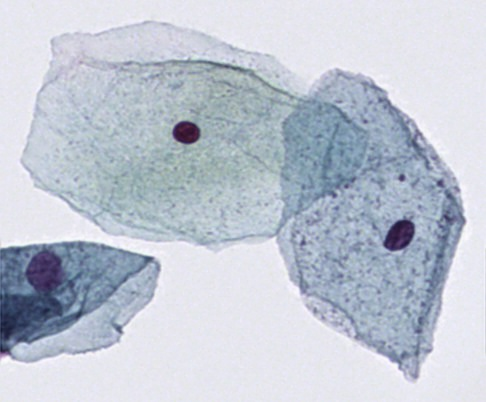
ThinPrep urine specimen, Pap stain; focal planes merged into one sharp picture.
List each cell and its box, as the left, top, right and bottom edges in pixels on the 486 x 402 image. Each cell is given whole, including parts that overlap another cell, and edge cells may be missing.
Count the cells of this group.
In this view: 3 superficial squamous cells.
Superficial squamous cells: left=21, top=21, right=367, bottom=251; left=277, top=69, right=465, bottom=381; left=1, top=241, right=161, bottom=362